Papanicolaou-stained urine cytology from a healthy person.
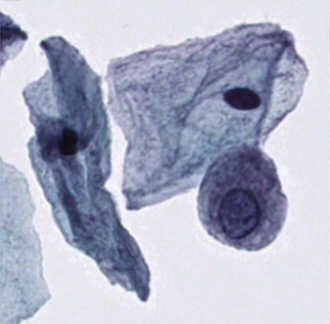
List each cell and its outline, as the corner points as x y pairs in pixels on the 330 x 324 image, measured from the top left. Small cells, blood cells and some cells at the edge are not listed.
- [289 32 271 22 238 24 211 38 193 38 179 46 157 46 114 58 109 62 105 77 107 107 127 140 121 173 121 192 127 210 139 210 188 192 203 182 211 171 245 160 261 151 267 136 299 104 309 74 307 64 295 52 295 41]: superficial squamous cell
- [47 36 41 41 41 50 49 61 49 68 43 77 28 84 23 90 31 124 35 128 35 135 28 145 29 160 43 192 51 202 55 224 61 228 67 242 94 257 105 276 113 283 131 290 137 298 147 300 151 290 149 269 137 242 121 223 116 199 105 188 111 176 111 124 103 102 101 82 77 48 64 38]: superficial squamous cell
- [235 146 219 156 205 172 197 194 197 214 205 229 222 244 245 252 257 252 272 243 283 228 287 216 287 197 281 187 277 169 264 151 255 146]: superficial squamous cell
3 superficial squamous cells.